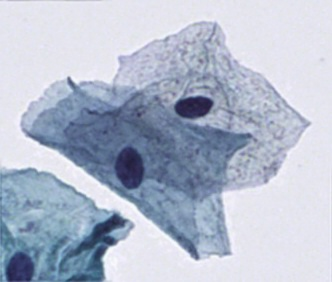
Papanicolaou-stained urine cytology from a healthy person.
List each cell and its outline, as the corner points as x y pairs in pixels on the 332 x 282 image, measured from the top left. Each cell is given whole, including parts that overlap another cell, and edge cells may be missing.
Superficial squamous cell at [121 57 112 89 116 96 116 121 124 136 126 161 174 190 190 195 218 195 224 191 264 185 273 178 288 149 296 143 308 125 308 119 292 109 262 75 233 60 218 23 192 23 175 35 158 39 140 51]
Superficial squamous cell at [24 111 20 128 27 136 71 159 110 187 115 194 132 201 142 215 179 242 193 258 206 259 213 255 225 257 231 252 220 197 228 180 228 163 236 149 236 141 230 133 192 125 155 93 130 91 98 81 75 83 62 79 45 90]
In this view: 2 superficial squamous cells.